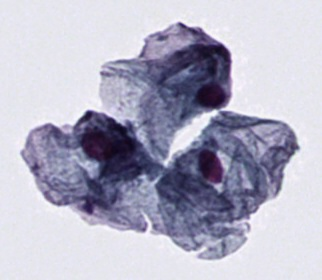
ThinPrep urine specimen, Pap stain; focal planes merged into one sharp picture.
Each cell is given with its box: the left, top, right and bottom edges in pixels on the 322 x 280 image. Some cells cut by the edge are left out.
Superficial squamous cells: left=99, top=22, right=233, bottom=168; left=21, top=110, right=167, bottom=234; left=155, top=110, right=299, bottom=260
3 superficial squamous cells.